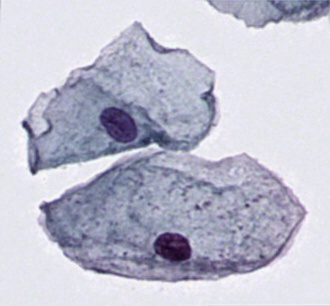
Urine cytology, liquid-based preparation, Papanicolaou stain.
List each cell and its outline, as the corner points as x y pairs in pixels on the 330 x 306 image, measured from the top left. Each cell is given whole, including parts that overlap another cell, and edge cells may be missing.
- [215 73 185 49 159 46 142 24 134 23 107 45 95 63 89 67 75 69 63 87 46 91 35 99 23 122 30 135 27 163 32 172 40 173 45 169 93 161 99 157 151 145 173 153 194 149 217 125 221 114 213 93]: superficial squamous epithelial cell
- [39 206 38 221 44 233 60 246 71 261 83 269 102 275 165 283 199 279 213 281 230 275 247 274 271 265 289 253 307 215 303 203 290 188 251 155 242 153 209 161 189 153 163 149 147 149 127 155 85 184 71 188 54 201 43 201]: superficial squamous epithelial cell
2 superficial squamous cells.